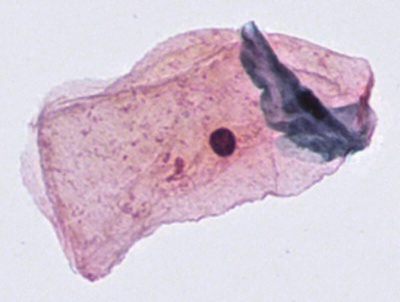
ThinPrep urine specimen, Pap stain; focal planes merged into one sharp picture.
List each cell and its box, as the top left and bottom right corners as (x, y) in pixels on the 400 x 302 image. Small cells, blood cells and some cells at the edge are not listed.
Superficial squamous cells: (238, 24), (378, 161); (22, 21), (347, 281)
In this view: 2 superficial squamous cells.